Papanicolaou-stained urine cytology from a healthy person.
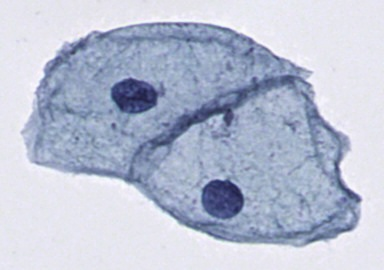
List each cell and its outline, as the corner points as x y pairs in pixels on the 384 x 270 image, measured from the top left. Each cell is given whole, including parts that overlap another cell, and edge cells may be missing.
Superficial squamous cell at [310 75 306 70 275 55 248 36 208 23 164 21 136 23 110 31 93 31 80 40 66 43 57 56 46 63 44 77 34 96 34 109 22 131 29 160 37 165 52 167 64 173 112 177 128 181 138 187 159 170 174 141 189 128 216 115 231 113 271 89 293 83 307 83]
Superficial squamous cell at [362 209 360 195 345 184 340 173 340 165 351 148 350 139 321 117 314 89 308 80 300 75 274 81 240 95 220 97 183 116 170 131 142 145 132 159 128 181 138 191 142 191 162 211 184 226 230 243 272 243 305 247 310 243 329 241 356 227]
Cells identified: 2 superficial squamous cells.